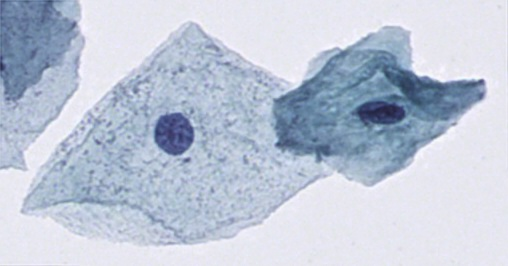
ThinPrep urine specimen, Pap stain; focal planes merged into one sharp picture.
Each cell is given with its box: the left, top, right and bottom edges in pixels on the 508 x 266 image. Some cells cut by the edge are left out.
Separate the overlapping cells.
Cells identified: 2 superficial squamous cells.
Superficial squamous cells: left=272, top=25, right=488, bottom=185; left=22, top=21, right=336, bottom=247